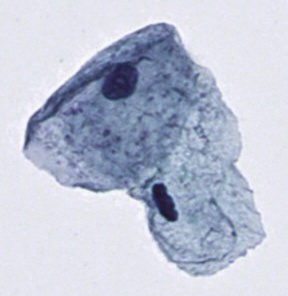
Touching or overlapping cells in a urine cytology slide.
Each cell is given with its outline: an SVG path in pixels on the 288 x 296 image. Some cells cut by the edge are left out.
Superficial squamous cell at d="M174 27L169 24L146 26L126 35L93 57L75 77L61 85L29 120L22 148L24 156L37 167L52 174L62 185L93 192L132 188L159 177L186 138L189 118L201 98L216 88L210 72L194 64Z"
Superficial squamous cell at d="M177 51L164 73L116 126L103 148L101 167L109 177L126 189L131 198L145 207L150 232L172 262L186 274L210 275L255 251L267 236V225L251 188L236 168L239 139L226 102L208 84L191 58Z"
Cells identified: 2 superficial squamous cells.